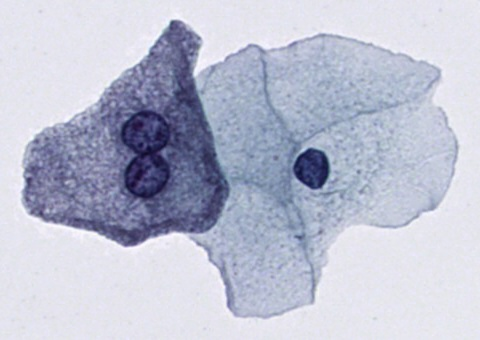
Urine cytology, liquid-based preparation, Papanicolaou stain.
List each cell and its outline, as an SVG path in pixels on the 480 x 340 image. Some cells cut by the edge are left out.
- d="M199 35L184 22L173 21L154 44L150 54L142 62L125 71L97 103L64 124L50 126L34 138L27 146L22 161V204L28 213L42 221L98 232L124 246H136L148 238L172 232L199 234L214 225L226 206L230 189L218 163L212 128L194 86V66L202 45Z": superficial squamous epithelial cell
- d="M437 67L366 42L334 34H318L272 50H264L250 44L199 74L194 100L173 117L161 140L139 147L136 157L161 162L174 175L186 196V207L181 220L183 231L206 251L222 275L229 311L240 318H273L289 310L311 305L316 297V286L326 266L332 242L344 230L354 224L377 228H401L439 205L452 180L458 156V140L443 110L432 101L442 79Z": superficial squamous epithelial cell
Cells identified: 2 superficial squamous cells.